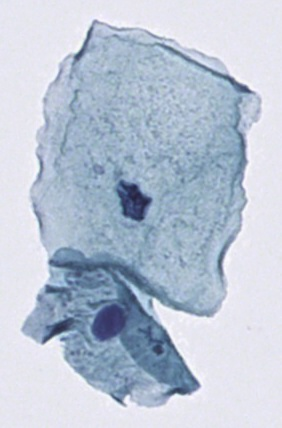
ThinPrep urine specimen, Pap stain; focal planes merged into one sharp picture.
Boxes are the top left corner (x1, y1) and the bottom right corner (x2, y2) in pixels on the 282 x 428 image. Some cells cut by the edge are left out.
1. Superficial squamous epithelial cell: x1=31, y1=20, x2=261, y2=318
2. Superficial squamous epithelial cell: x1=21, y1=248, x2=199, y2=408
In this view: 2 superficial squamous cells.